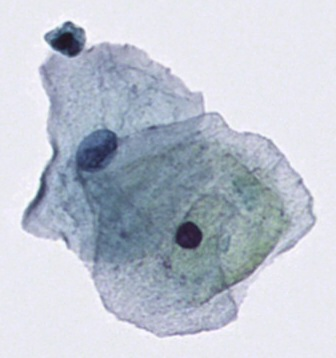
Urine cytology, liquid-based preparation, Papanicolaou stain.
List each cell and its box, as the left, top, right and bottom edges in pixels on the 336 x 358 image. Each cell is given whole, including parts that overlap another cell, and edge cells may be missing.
Superficial squamous cells: left=20, top=43, right=208, bottom=263; left=88, top=113, right=316, bottom=337
Cells identified: 2 superficial squamous cells.